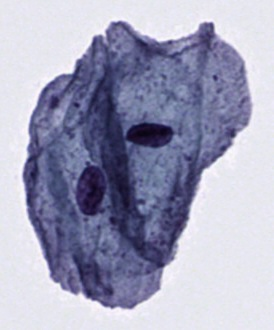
Papanicolaou-stained urine cytology from a healthy person.
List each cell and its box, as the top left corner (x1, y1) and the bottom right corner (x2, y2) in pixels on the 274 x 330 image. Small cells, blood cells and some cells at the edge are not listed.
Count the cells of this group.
Cells identified: 2 superficial squamous cells.
1. Superficial squamous epithelial cell: x1=79, y1=21, x2=253, y2=269
2. Superficial squamous epithelial cell: x1=23, y1=35, x2=166, y2=309